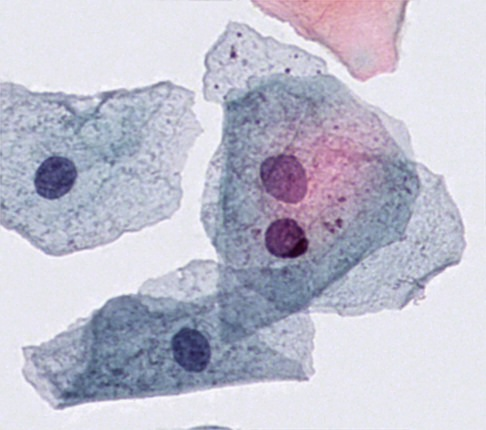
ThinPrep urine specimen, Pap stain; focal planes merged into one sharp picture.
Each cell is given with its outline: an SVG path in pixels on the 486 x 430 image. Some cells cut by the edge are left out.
1. Superficial squamous epithelial cell: d="M194 92L171 81H160L139 89H113L98 95L31 93L20 87L5 89L1 150L3 225L41 252L64 257L69 253L107 245L124 233L139 231L172 216L181 204L182 167L189 150L201 133L194 112Z"
2. Superficial squamous epithelial cell: d="M334 76L308 70L255 72L222 97L216 152L198 187L197 197L206 242L220 273L222 327L234 351L242 344L286 323L333 283L377 257L395 237L419 198L414 144L408 127L396 116Z"
3. Superficial squamous epithelial cell: d="M229 97L223 107L220 159L222 214L227 236V273L231 280L244 288L260 305L276 314L295 319L317 316L334 321L391 318L407 313L413 304L424 297V289L455 268L466 255V225L446 175L415 160L394 134L348 90L313 80L284 77Z"
4. Superficial squamous epithelial cell: d="M315 324L307 314L303 299L284 275L271 269H240L219 265L211 259H199L177 271L149 279L141 285V291L136 295H119L109 299L103 307L90 316L77 320L51 341L27 347L23 352V375L40 396L57 409L96 401L183 395L205 389L235 387L262 381H309L315 372L311 357Z"
Cells identified: 4 superficial squamous cells.